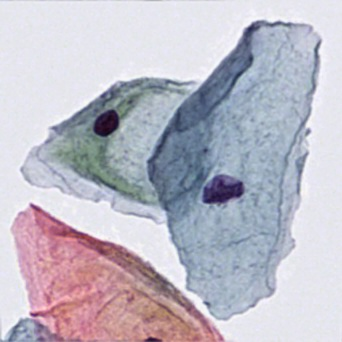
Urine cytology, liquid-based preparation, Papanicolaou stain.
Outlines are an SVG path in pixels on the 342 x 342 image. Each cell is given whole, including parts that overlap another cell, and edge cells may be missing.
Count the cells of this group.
2 superficial squamous cells.
1. Superficial squamous cell: d="M214 96L202 89H196L193 84L171 79L142 77L114 83L91 105L67 121L53 126L44 142L30 151L21 165V173L35 187L60 190L67 195L89 201H111L114 210L128 215H138L155 221H169L180 217L192 208L215 168V151L211 137Z"
2. Superficial squamous cell: d="M305 23H251L233 51L203 86L180 104L165 127L147 164L148 181L163 209L179 259L186 269L187 287L203 299L209 313L221 321L248 311L261 299L272 296L277 289V268L295 248L291 225L301 203V175L309 154L307 122L321 68V39L312 26Z"